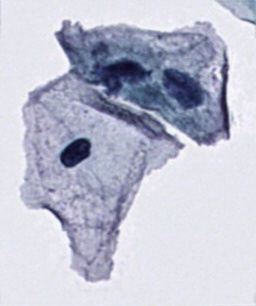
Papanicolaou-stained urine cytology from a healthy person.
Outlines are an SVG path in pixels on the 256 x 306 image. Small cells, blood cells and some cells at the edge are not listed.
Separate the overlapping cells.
In this view: 2 superficial squamous cells.
- d="M57 30L58 43L65 50L73 72L86 83L109 97H121L146 111H152L202 145H215L229 137L232 117L226 103V83L230 73L228 49L212 24L200 21L172 31H144L129 25H104L96 29H84L69 19Z": superficial squamous epithelial cell
- d="M72 69L30 93L22 109L26 125V177L20 196L26 206L32 209H48L57 216L70 241V264L75 272L90 283H102L109 278L114 269L119 227L133 205L141 182L148 172L161 167L180 153L182 141L167 132L162 121L126 101H120L108 88L90 81Z": superficial squamous epithelial cell